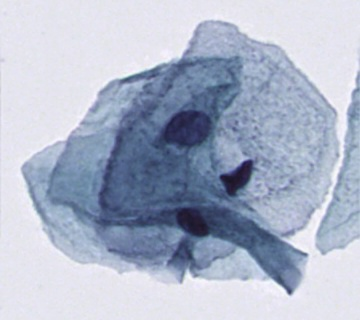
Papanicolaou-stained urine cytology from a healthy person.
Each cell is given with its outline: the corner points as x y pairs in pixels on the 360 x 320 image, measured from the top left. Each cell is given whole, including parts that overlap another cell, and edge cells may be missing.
Superficial squamous cell at [225 20 207 20 199 26 136 110 112 149 101 195 101 215 110 226 123 234 134 235 155 244 174 262 199 271 208 270 220 261 266 250 297 236 297 233 300 235 319 215 329 199 332 178 341 151 336 132 336 112 312 86 294 60 282 49 263 44 238 32]
Superficial squamous cell at [244 56 221 59 187 56 160 60 134 69 105 84 83 114 74 132 55 147 29 161 20 172 48 241 78 264 115 275 134 276 143 281 162 280 188 285 245 280 244 221 240 201 229 182 219 173 213 159 214 142 220 124 247 79 248 63]
Superficial squamous cell at [116 217 152 228 175 228 206 241 237 247 250 256 279 291 291 300 297 299 298 288 312 263 309 253 290 244 256 216 226 204 195 203 152 207]
Cells identified: 3 superficial squamous cells.